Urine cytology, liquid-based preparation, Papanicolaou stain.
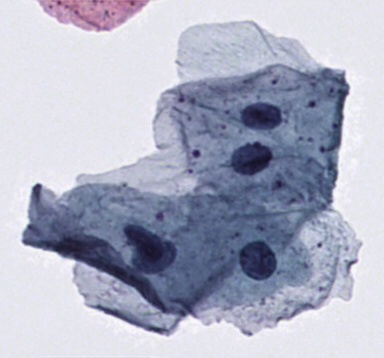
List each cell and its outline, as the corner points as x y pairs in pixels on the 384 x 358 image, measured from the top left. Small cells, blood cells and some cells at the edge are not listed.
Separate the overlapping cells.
Cells identified: 2 superficial squamous cells.
1. Superficial squamous cell: [187 27 177 33 172 43 178 81 152 106 150 131 153 148 173 174 183 179 213 208 245 217 290 246 321 211 327 211 335 202 346 135 350 80 335 62 320 61 305 46 283 32 272 31 256 23 239 20 226 24]
2. Superficial squamous cell: [20 230 24 239 33 246 63 261 94 269 133 290 153 308 182 320 228 329 253 339 266 335 279 319 289 322 296 316 308 298 309 286 314 278 313 264 300 237 291 228 269 215 256 201 234 196 192 196 119 184 81 183 64 188 45 199 29 215]